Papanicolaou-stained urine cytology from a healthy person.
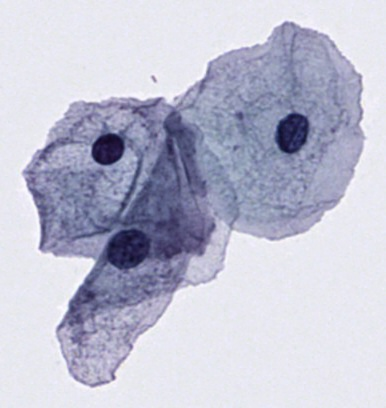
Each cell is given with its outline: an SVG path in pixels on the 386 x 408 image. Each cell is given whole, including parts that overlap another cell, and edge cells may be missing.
Superficial squamous epithelial cell at d="M294 22H285L274 29L271 38L259 46L233 50L211 61L204 79L174 102L167 123L169 142L181 159L191 190L228 227L266 240H284L307 231L318 223L325 212L335 207L353 179L355 165L365 142L359 124L363 116L361 76L332 39L319 31L297 26Z"
Superficial squamous epithelial cell at d="M197 130L186 123L161 96L146 100L107 98L101 102L77 101L70 105L65 115L49 130L47 144L23 170V180L39 212V250L45 254L65 258L101 260L112 237L121 230H131L147 239H151L158 230L168 240H180L185 231L184 223L173 217L171 211L181 180L199 200L210 206L193 168V157L199 144Z"
Superficial squamous epithelial cell at d="M179 119L175 118V127L169 135L167 147L151 166L120 226L107 238L95 268L71 298L67 313L57 328V340L67 360L69 374L87 386H104L114 380L118 367L131 354L137 338L162 317L176 291L183 286L209 283L223 269L231 227L224 215L217 210L207 190L205 174L195 158L192 142L186 141L177 130L182 129L185 133H191Z"
In this view: 3 superficial squamous cells.